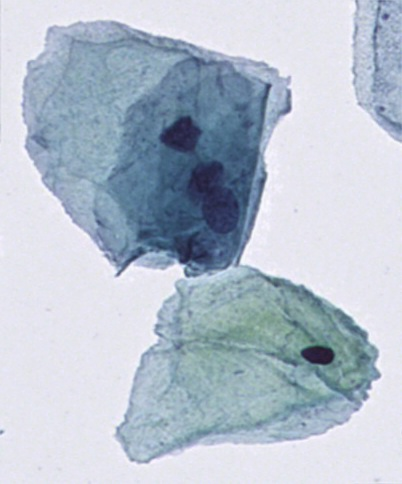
ThinPrep urine specimen, Pap stain; focal planes merged into one sharp picture.
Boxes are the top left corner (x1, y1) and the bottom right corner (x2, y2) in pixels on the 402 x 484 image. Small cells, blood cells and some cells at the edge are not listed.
Superficial squamous epithelial cell at x1=23, y1=22, x2=291, y2=274
Superficial squamous epithelial cell at x1=115, y1=266, x2=379, y2=462
In this view: 2 superficial squamous cells.